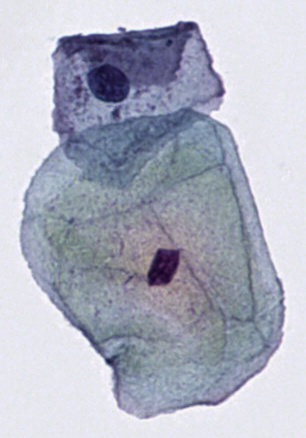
Touching or overlapping cells in a urine cytology slide.
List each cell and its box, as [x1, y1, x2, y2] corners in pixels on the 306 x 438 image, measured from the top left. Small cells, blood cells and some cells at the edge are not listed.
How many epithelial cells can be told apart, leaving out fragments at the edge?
2 superficial squamous cells.
Superficial squamous cells: [51, 21, 225, 189]; [19, 109, 285, 419]